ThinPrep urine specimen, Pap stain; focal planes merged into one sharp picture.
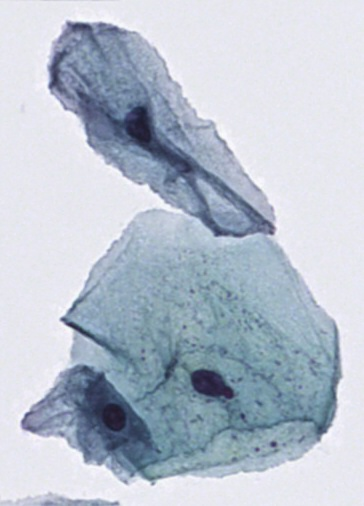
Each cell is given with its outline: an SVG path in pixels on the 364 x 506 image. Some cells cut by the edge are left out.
Superficial squamous epithelial cell at d="M65 22L50 49L48 87L67 110L81 118L91 147L130 181L148 186L165 203L198 219L205 228L219 237L245 239L250 235L272 236L274 211L264 194L219 138L213 123L201 118L191 108L181 88L169 75L158 51L139 34L104 21Z"
Superficial squamous epithelial cell at d="M135 214L119 231L104 258L85 277L72 306L60 321L73 332L68 379L82 390L91 403L104 447L136 477L146 480L192 475L222 478L258 472L307 449L325 431L332 416L340 368L336 331L323 304L308 289L283 251L256 226L235 213L215 209L191 210L184 213L144 209Z"
Superficial squamous epithelial cell at d="M71 366L56 377V383L49 394L24 415L22 428L37 435L64 439L78 449L91 465L106 463L122 482L132 483L138 474L140 461L152 448L146 423L103 374L85 365Z"
3 superficial squamous cells.